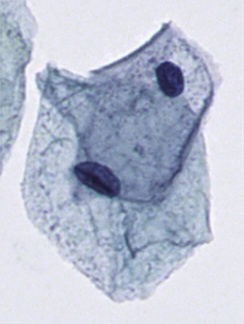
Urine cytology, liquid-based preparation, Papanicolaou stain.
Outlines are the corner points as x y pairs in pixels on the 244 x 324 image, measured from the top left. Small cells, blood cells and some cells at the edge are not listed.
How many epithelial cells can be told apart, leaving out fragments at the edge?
In this view: 2 superficial squamous cells.
1. Superficial squamous cell: [174 20 167 19 130 54 91 70 90 77 97 88 97 105 86 124 72 164 72 192 76 204 109 200 141 206 155 205 163 201 172 188 209 118 223 82 210 53 187 37]
2. Superficial squamous cell: [50 65 40 72 38 78 40 108 28 146 26 170 22 180 22 197 30 221 56 246 59 254 74 264 105 295 116 302 148 299 171 273 190 258 198 246 212 240 210 175 206 161 206 145 200 132 200 120 187 103 158 88 135 82 93 82 64 68]